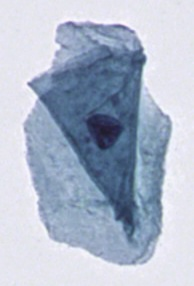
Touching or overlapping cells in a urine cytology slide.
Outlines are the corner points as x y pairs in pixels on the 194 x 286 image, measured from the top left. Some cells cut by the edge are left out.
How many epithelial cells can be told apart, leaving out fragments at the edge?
2 superficial squamous cells.
- [66 22 54 30 49 63 29 86 41 105 58 123 76 156 105 190 117 216 128 225 135 225 133 190 138 155 138 97 145 49 132 26 96 21]: superficial squamous cell
- [64 23 59 28 59 47 52 67 33 83 39 101 25 119 23 127 27 143 27 165 39 197 39 217 54 241 80 247 93 256 116 265 143 265 154 254 163 229 163 179 169 139 173 130 172 123 151 95 143 90 141 71 145 65 145 54 137 43 131 44 124 41 123 34 117 30 118 25]: superficial squamous cell